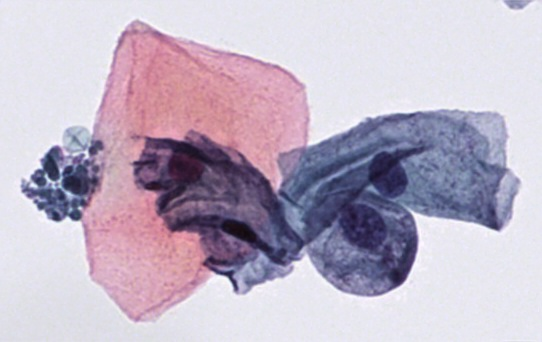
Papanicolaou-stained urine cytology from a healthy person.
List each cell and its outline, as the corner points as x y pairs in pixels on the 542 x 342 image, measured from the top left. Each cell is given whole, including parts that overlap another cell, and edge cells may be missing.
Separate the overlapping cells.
4 superficial squamous cells.
- [505 121 501 115 491 111 423 111 382 115 366 119 351 130 317 145 284 153 279 157 279 168 283 175 279 188 281 223 303 245 309 246 339 219 354 198 364 191 371 191 405 211 426 217 471 221 491 229 503 229 513 215 513 198 521 187 517 175 507 167]: superficial squamous cell
- [136 19 125 30 114 56 96 123 88 168 83 232 93 282 132 321 149 325 152 319 175 310 190 291 199 288 214 272 223 271 228 264 248 255 264 232 272 213 283 201 283 194 286 194 288 198 301 176 310 121 307 88 288 71 262 60 180 40]: superficial squamous cell
- [146 141 144 151 133 168 133 175 151 195 155 213 163 225 177 235 191 237 197 241 201 263 209 274 227 277 235 293 240 295 249 293 259 283 292 274 295 263 305 249 305 240 285 219 283 204 261 170 233 149 206 135 192 134 180 139]: superficial squamous cell
- [352 167 327 180 314 193 303 214 301 237 308 257 331 285 352 295 378 297 400 286 411 271 419 246 417 225 404 206 372 183 366 168]: superficial squamous cell